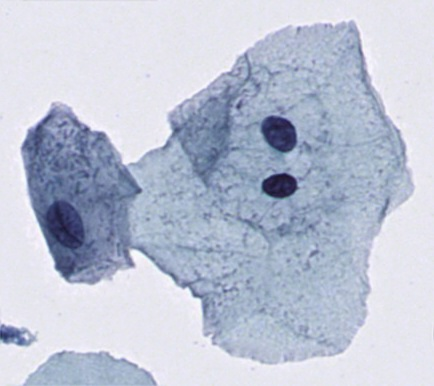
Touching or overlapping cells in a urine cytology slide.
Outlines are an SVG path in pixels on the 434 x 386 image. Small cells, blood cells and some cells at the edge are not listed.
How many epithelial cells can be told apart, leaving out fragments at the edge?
2 superficial squamous cells.
- d="M351 21L335 25L315 23L305 27H287L255 43L236 60L229 72L219 76L195 97L177 105L168 117L173 129L170 140L163 146L149 151L139 161L124 167L117 179L115 198L127 245L147 255L177 285L188 288L195 297L203 300V331L224 351L235 357H246L264 365H281L311 357H333L342 353L367 317V299L371 290L367 267L372 241L387 213L413 194V178L407 166L405 142L386 114L379 93L371 85L357 26Z": superficial squamous epithelial cell
- d="M55 103L46 116L30 128L21 147L29 197L53 261L62 277L71 283L92 285L114 276L117 271L127 269L131 265L129 209L137 192V184L131 179L108 136L79 121L68 105Z": superficial squamous epithelial cell